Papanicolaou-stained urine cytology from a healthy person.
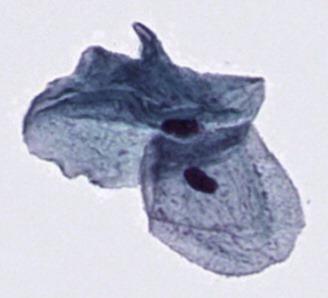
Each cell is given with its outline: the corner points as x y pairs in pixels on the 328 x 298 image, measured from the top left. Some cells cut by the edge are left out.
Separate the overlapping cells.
2 superficial squamous cells.
Superficial squamous cell at [265 82 261 77 198 73 179 67 166 55 156 35 147 27 136 23 134 29 140 41 138 56 130 57 106 51 98 45 87 48 70 77 58 77 50 82 30 103 22 121 22 136 32 155 56 163 66 177 86 177 93 184 108 189 135 187 151 183 185 163 209 162 231 148 236 131 251 123 260 111 266 97]
Superficial squamous cell at [158 135 144 155 140 181 142 205 148 214 148 229 154 237 204 270 225 277 243 277 259 273 289 257 297 237 306 225 300 195 283 166 262 143 253 125 246 123 232 127 216 127 188 143]